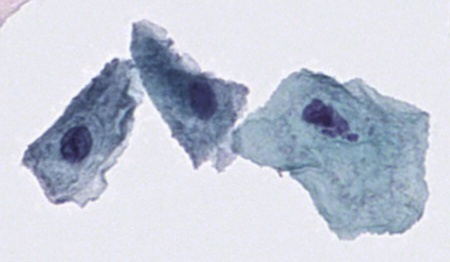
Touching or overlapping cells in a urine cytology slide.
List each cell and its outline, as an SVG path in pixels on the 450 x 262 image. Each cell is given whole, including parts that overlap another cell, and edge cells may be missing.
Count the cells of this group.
In this view: 3 superficial squamous cells.
- d="M138 21L132 27L129 51L143 87L196 167H201L225 141L247 107L249 89L247 85L203 73L193 59L178 52L168 32L151 21Z": superficial squamous cell
- d="M129 60L111 61L69 103L62 116L23 153L22 165L37 177L51 203L87 205L105 193V175L124 153L135 126L136 113L145 98L140 77Z": superficial squamous cell
- d="M229 137L230 146L239 157H245L257 165L289 173L302 184L313 199L315 209L339 239L350 241L364 233H403L420 219L429 194L425 183L429 115L413 105L382 95L360 79L340 83L323 73L301 69L290 74L275 90L271 99L264 106L255 109Z": superficial squamous cell